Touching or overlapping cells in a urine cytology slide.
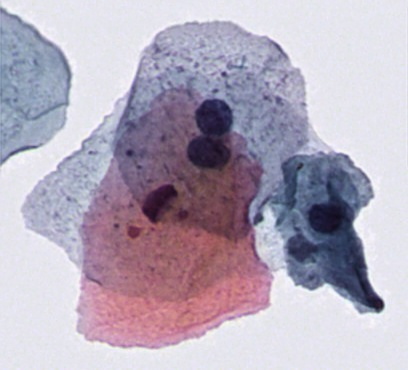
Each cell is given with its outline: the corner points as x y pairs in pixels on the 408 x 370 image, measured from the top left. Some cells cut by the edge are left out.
Superficial squamous epithelial cell at [175 26 158 33 143 54 132 79 113 150 142 207 151 217 166 224 181 225 216 234 224 239 239 240 262 217 267 200 293 176 297 164 296 150 309 137 310 109 307 88 300 69 294 67 277 41 256 35 246 27 235 24 192 22]
Superficial squamous epithelial cell at [24 206 26 228 60 244 73 265 98 286 121 296 177 303 224 280 268 276 283 268 297 270 314 267 327 252 335 234 359 213 360 197 337 156 325 147 317 129 311 129 295 109 273 95 256 69 238 66 215 73 202 73 182 65 163 70 127 91 105 113 98 129 83 143 83 148 53 169 30 193]
Superficial squamous epithelial cell at [287 160 286 177 273 191 272 214 285 252 290 280 299 292 332 285 339 297 346 298 363 316 380 315 384 307 369 281 366 248 354 227 356 216 373 199 372 185 364 173 354 166 352 158 346 152 333 152 323 156 297 156]
Superficial squamous epithelial cell at [200 90 186 88 163 92 133 119 112 154 94 204 82 222 86 259 81 289 79 332 81 337 88 336 94 344 106 344 116 350 137 347 150 351 163 350 197 339 226 322 253 317 271 307 271 269 257 252 256 224 251 215 251 202 260 189 263 178 262 163 258 154 247 148 245 135 239 130 230 129]
4 superficial squamous cells.